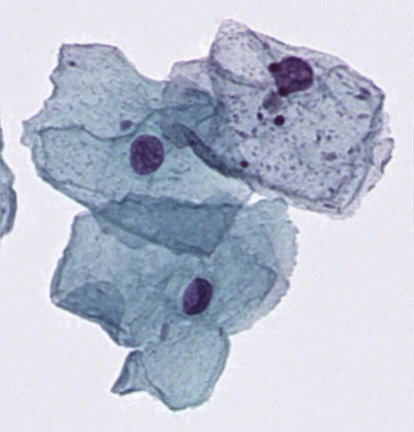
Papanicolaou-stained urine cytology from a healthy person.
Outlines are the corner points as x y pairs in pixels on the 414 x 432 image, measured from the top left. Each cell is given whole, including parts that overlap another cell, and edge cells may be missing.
1. Superficial squamous epithelial cell: [225 20 218 27 211 52 205 60 179 62 172 67 163 91 163 122 167 134 187 146 214 170 229 178 243 180 261 196 279 196 289 200 295 208 325 214 338 220 348 219 357 212 364 195 380 180 392 157 393 138 389 134 389 118 383 110 383 92 371 80 331 54 323 54 304 46 293 46 260 34 235 20]
2. Superficial squamous epithelial cell: [63 45 59 52 58 64 51 74 52 94 41 112 27 121 21 131 22 142 30 149 38 174 46 183 88 208 101 226 128 244 156 244 180 254 207 254 217 248 230 230 239 210 251 198 253 190 251 176 241 158 241 140 222 101 205 87 185 76 172 76 165 82 149 80 137 72 123 52 106 44]
3. Superficial squamous epithelial cell: [281 198 265 198 251 204 240 204 232 200 214 200 198 204 177 198 130 194 76 216 71 236 51 280 49 296 57 307 101 327 117 346 130 348 124 368 113 384 115 395 149 392 172 410 188 410 208 400 227 364 231 349 230 336 251 327 272 311 289 290 290 277 297 262 297 226 289 216 286 201]
In this view: 3 superficial squamous cells.